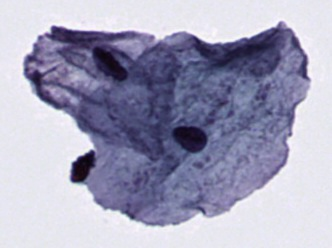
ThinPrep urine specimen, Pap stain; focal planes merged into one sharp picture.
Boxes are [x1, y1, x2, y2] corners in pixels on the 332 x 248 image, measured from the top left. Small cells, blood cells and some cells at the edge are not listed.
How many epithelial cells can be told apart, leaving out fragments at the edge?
In this view: 2 superficial squamous cells.
Superficial squamous cells: [22, 26, 178, 166]; [76, 23, 310, 226]